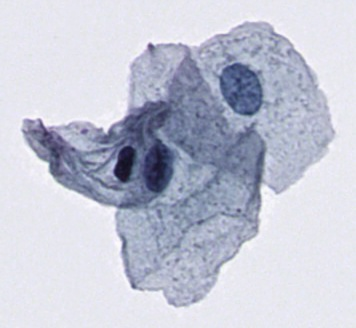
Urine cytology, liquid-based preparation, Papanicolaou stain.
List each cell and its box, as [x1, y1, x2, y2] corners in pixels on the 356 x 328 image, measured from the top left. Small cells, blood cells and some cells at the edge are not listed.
1. Superficial squamous cell: [154, 22, 334, 192]
2. Superficial squamous cell: [22, 104, 175, 208]
3. Superficial squamous cell: [114, 40, 267, 307]
In this view: 3 superficial squamous cells.